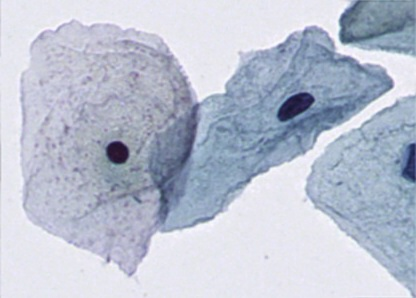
ThinPrep urine specimen, Pap stain; focal planes merged into one sharp picture.
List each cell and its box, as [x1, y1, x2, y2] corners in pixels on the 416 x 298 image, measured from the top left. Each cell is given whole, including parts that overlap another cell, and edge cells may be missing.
Superficial squamous cells: [148, 25, 394, 231]; [20, 21, 200, 275]
In this view: 2 superficial squamous cells.